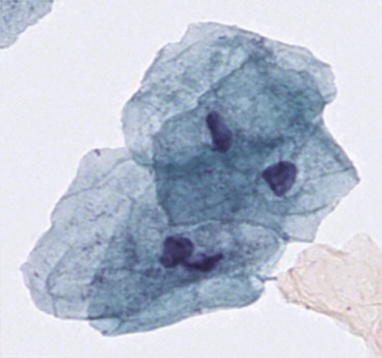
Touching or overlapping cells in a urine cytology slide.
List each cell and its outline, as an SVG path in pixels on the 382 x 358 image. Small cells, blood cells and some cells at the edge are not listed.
- d="M194 23L182 35L161 48L148 71L129 94L118 132L124 147L141 170L166 180L217 178L265 181L280 178L295 164L320 125L326 108L337 95L338 79L334 69L323 57L293 45L270 41L234 27Z": superficial squamous cell
- d="M239 64L205 94L184 106L154 139V175L168 221L180 225L200 220H216L289 234L301 240L316 241L320 227L356 188L359 168L339 142L321 87L307 71L294 66L272 65L262 58Z": superficial squamous cell
- d="M282 221L269 204L240 180L226 155L215 146L179 139H159L128 148L105 147L90 152L81 161L70 187L51 216L45 237L36 252L23 261L21 276L30 298L45 315L84 319L114 317L125 311H133L141 305L171 300L202 284L247 277L252 274L255 265H266L277 254L282 240Z": superficial squamous cell
- d="M270 152L256 150L190 154L168 164L152 180L125 215L94 275L85 308L90 326L97 337L112 340L151 333L156 328L166 329L213 310L243 308L258 300L270 288L286 266L293 248L294 232L290 200L291 177Z": superficial squamous cell
Cells identified: 4 superficial squamous cells.